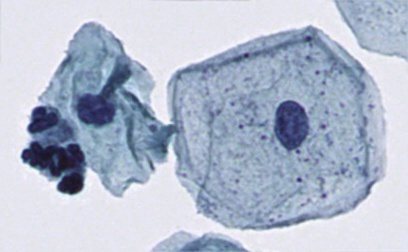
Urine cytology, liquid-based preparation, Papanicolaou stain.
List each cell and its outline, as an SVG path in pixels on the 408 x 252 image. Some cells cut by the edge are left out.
1. Superficial squamous epithelial cell: d="M89 21L75 31L72 42L65 50L66 60L52 76L48 89L40 100L56 110L70 127L84 162L97 172L109 193L120 199L134 182L147 184L154 176L157 165L167 162V149L179 136V131L175 125L165 126L155 117L151 94L156 87V80L152 73L126 56L124 43L99 21Z"
2. Superficial squamous epithelial cell: d="M314 26L254 38L246 44L177 70L169 80L168 114L172 122L170 148L176 160V176L192 194L198 211L210 220L227 228L269 230L293 226L316 218H332L356 207L365 199L373 185L383 178L388 162L384 147L386 123L380 90L363 65L355 61L344 46Z"
2 superficial squamous cells.